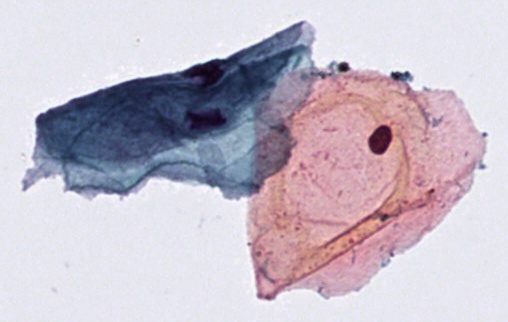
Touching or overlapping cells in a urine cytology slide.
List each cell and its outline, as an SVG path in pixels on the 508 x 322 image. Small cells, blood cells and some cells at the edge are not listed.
1. Superficial squamous cell: d="M312 27L308 23L294 25L225 63L212 67L202 65L182 73H168L120 83L40 113L36 118V145L32 166L22 179L23 189L27 191L46 177L60 175L66 190L86 199L104 194L130 195L140 191L154 178L188 185L218 187L230 199L253 196L265 180L283 168L292 153L294 135L290 129V117L308 97L316 71L312 62Z"
2. Superficial squamous cell: d="M457 94L449 89L415 91L408 83L391 75L380 74L372 69H351L344 63H338L326 71H320L313 65L302 66L277 80L256 107V144L244 167L250 198L246 212V236L254 267L257 296L264 301H272L282 291L311 289L326 299L356 293L364 288L389 260L412 249L450 213L469 191L476 170L484 162L488 139L474 125Z"
2 superficial squamous cells.